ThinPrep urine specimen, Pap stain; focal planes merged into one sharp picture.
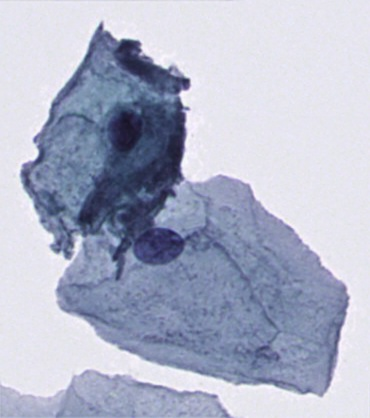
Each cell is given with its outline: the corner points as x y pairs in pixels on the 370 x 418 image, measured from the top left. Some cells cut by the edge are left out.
- [104 28 93 35 84 61 53 101 49 119 35 138 35 145 39 150 38 158 24 164 21 170 21 183 31 197 43 227 57 237 57 243 61 247 73 245 77 235 94 234 115 219 119 221 125 236 137 235 153 221 162 201 181 179 179 167 185 151 187 131 185 109 179 101 179 94 191 87 189 79 178 71 165 71 142 54 141 45 136 40 119 41]: superficial squamous cell
- [83 210 81 224 85 237 81 251 60 277 55 290 56 302 62 310 90 322 98 336 107 343 155 365 183 369 235 385 273 385 298 395 327 393 337 364 339 335 349 305 347 287 323 267 315 253 303 244 289 225 273 216 254 198 248 184 225 175 217 175 201 183 188 183 181 180 174 171 157 171 136 176 107 171]: superficial squamous cell
In this view: 2 superficial squamous cells.